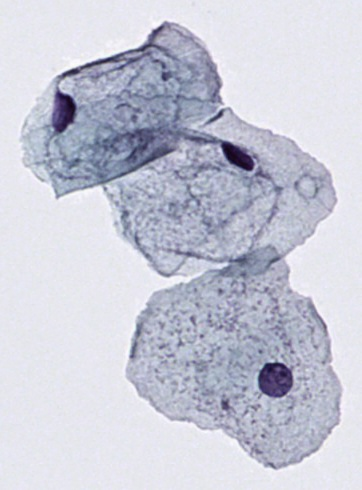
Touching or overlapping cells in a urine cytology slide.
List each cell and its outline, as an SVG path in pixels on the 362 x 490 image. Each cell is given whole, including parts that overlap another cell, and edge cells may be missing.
Superficial squamous cell at d="M198 36L178 23H161L138 49L85 63L55 77L39 97L38 104L23 125V163L27 169L42 180L49 181L57 194L68 195L129 175L169 155L186 136L202 130L223 109V103L219 99L221 79L217 68Z"
Superficial squamous cell at d="M96 132L92 163L107 196L116 230L141 249L156 268L170 275H229L261 270L296 248L307 233L318 225L335 198L331 173L324 163L287 136L240 118L220 99H207L177 92L170 95L121 92L111 113L101 122Z"
Superficial squamous cell at d="M260 247L242 255L229 266L207 271L191 281L154 292L147 307L136 319L135 335L131 341L127 364V378L135 385L137 393L173 421H190L207 431H223L234 438L253 459L266 467L282 469L304 460L323 445L341 419L339 405L343 388L331 366L333 347L324 320L319 317L309 297L299 295L289 287V265L285 259L269 248Z"
In this view: 3 superficial squamous cells.